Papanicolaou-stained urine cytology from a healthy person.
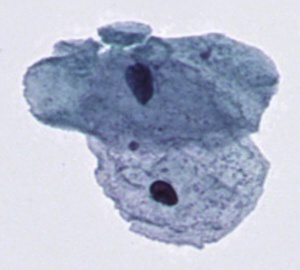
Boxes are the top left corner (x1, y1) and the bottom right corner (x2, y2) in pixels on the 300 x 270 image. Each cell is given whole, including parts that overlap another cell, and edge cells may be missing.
1. Superficial squamous epithelial cell: x1=24, y1=33, x2=280, y2=155
2. Superficial squamous epithelial cell: x1=79, y1=48, x2=271, y2=251
2 superficial squamous cells.